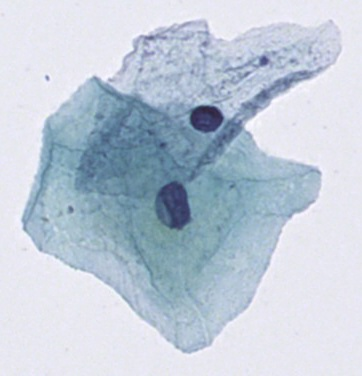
Touching or overlapping cells in a urine cytology slide.
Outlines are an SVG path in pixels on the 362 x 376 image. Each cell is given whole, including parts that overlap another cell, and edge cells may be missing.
- d="M337 26L332 22H323L318 26L281 22L251 29L235 40H223L211 34L205 20H189L164 26L137 37L133 50L107 87L99 120L81 157L80 183L84 189L117 202L145 203L158 199L165 190L190 180L212 163L243 132L245 123L267 107L271 100L294 86L315 78L336 61L341 51V34Z": superficial squamous cell
- d="M92 78L47 118L43 129L39 170L23 213L25 232L33 238L38 248L47 254L55 255L77 270H87L114 287L142 319L160 331L175 348L182 352H198L215 340L228 321L246 309L271 261V254L277 246L283 226L291 216L314 202L319 194L321 174L315 166L267 155L260 150L248 131L234 122H228L212 132L201 130L176 120L137 98L119 93L99 78Z": superficial squamous cell
Cells identified: 2 superficial squamous cells.